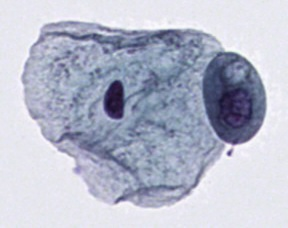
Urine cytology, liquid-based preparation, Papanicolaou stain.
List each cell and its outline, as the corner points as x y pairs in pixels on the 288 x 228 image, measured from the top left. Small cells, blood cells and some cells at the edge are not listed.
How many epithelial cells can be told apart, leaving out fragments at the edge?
Cells identified: 1 superficial squamous cell and 1 urothelial cell.
- [226 52 214 59 204 74 204 104 208 118 222 140 230 144 244 144 253 139 264 124 266 89 260 74 244 56]: urothelial cell
- [44 26 30 50 22 73 26 110 38 122 42 134 59 151 76 160 76 172 84 178 91 194 107 204 128 202 145 208 163 208 191 193 224 150 224 144 214 134 210 118 210 106 220 90 220 72 216 67 217 60 222 55 219 41 199 30 131 31 83 22 54 22]: superficial squamous cell